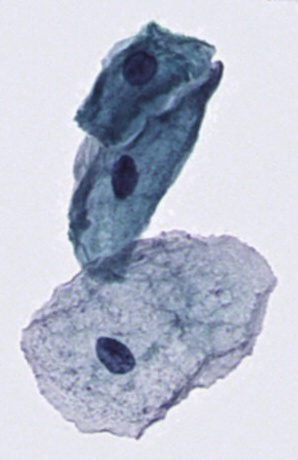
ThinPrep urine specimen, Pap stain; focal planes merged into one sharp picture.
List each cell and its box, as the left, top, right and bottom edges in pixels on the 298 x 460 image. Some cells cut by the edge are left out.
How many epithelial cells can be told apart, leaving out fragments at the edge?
Cells identified: 3 superficial squamous cells.
Superficial squamous epithelial cell at left=75, top=22, right=221, bottom=142
Superficial squamous epithelial cell at left=68, top=60, right=223, bottom=284
Superficial squamous epithelial cell at left=21, top=230, right=277, bottom=440